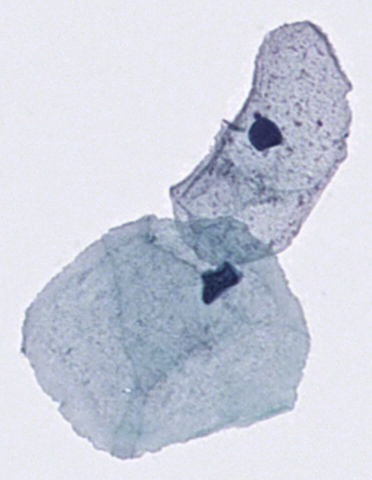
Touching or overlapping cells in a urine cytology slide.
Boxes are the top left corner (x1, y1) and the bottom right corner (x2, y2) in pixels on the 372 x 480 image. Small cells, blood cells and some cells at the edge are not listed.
Superficial squamous cells: x1=168, y1=20, x2=352, y2=264; x1=22, y1=216, x2=310, y2=460
Cells identified: 2 superficial squamous cells.